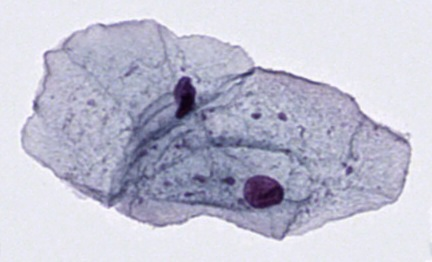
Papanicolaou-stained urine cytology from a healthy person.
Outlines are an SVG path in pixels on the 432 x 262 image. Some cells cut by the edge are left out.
- d="M246 51L237 45L206 35L177 37L164 25L152 19H134L108 25L92 24L82 31L72 33L59 46L45 52L44 75L34 96V111L23 125L20 135L22 147L32 159L68 183L77 195L108 207H116L138 189L158 159L165 141L176 127L200 117L207 107L228 104L245 88L256 71Z": superficial squamous epithelial cell
- d="M411 147L388 127L377 125L363 112L353 96L338 88L289 72L255 67L208 93L198 96L180 92L156 100L139 120L126 142L123 158L117 164L111 181V204L113 208L134 221L158 227L176 225L198 216H212L241 225L272 240H282L291 234L314 230L329 221L395 202L401 194L411 164Z": superficial squamous epithelial cell
Cells identified: 2 superficial squamous cells.